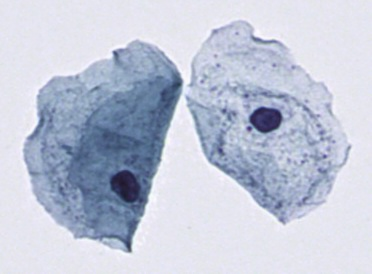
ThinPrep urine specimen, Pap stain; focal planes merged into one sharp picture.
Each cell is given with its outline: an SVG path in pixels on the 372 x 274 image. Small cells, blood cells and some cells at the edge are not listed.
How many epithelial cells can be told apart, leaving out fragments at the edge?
In this view: 2 superficial squamous cells.
1. Superficial squamous epithelial cell: d="M234 21L216 29L194 57L186 93L187 105L206 159L242 185L258 204L280 222L290 223L322 205L332 190L337 173L347 161L350 145L334 117L330 91L296 65L290 51L280 41L260 39L248 22Z"
2. Superficial squamous epithelial cell: d="M145 41H132L127 47L116 50L110 59L94 63L80 75L49 80L40 89L36 99L38 125L24 144V161L30 173L32 189L42 207L75 236L96 239L123 253H128L132 247L133 235L144 213L152 180L160 165L167 129L182 92L181 75L174 63L161 50Z"